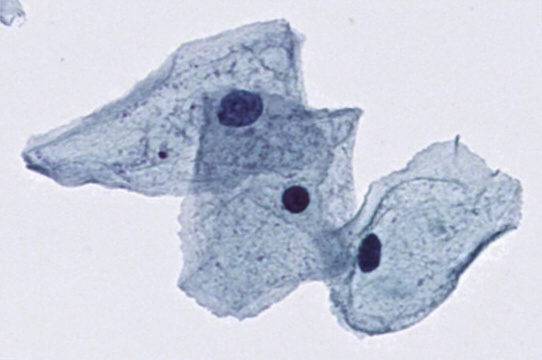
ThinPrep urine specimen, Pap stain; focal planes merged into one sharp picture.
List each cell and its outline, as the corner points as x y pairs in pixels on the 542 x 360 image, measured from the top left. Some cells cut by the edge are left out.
- [361 112 357 108 309 108 305 101 301 69 301 50 305 40 286 20 268 20 185 42 125 97 111 102 90 116 75 119 51 132 32 137 23 149 23 161 29 169 65 186 101 184 109 188 130 190 143 196 185 196 195 190 228 192 255 174 292 178 321 172 337 147 353 143]: superficial squamous cell
- [357 108 322 110 281 98 257 104 238 100 210 123 195 152 192 186 185 193 179 210 179 238 183 252 183 269 177 281 180 291 221 318 253 318 291 294 302 282 331 282 351 274 351 234 359 216 359 198 353 179 353 145 357 123 361 118 361 112]: superficial squamous cell
- [521 184 503 172 493 172 457 138 431 144 413 156 403 170 387 174 372 183 366 190 363 206 355 217 343 227 317 240 323 261 323 280 329 283 329 300 339 324 357 336 380 336 413 327 427 318 441 302 450 297 472 261 491 242 516 229 521 221]: superficial squamous cell
In this view: 3 superficial squamous cells.